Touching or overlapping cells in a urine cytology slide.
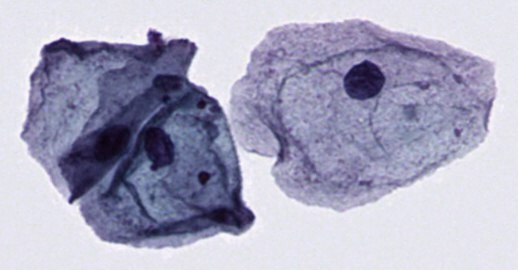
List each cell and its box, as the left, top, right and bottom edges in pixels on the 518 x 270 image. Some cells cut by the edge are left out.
Superficial squamous cell at left=21, top=29, right=196, bottom=203
Superficial squamous cell at left=229, top=19, right=495, bottom=211
Superficial squamous cell at left=57, top=71, right=255, bottom=250
In this view: 3 superficial squamous cells.